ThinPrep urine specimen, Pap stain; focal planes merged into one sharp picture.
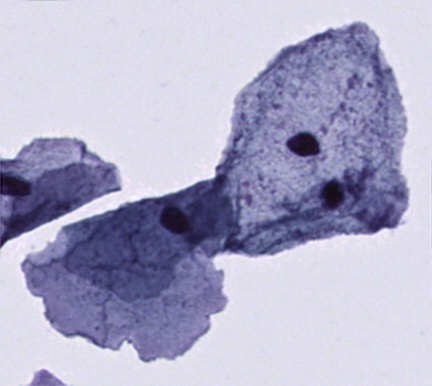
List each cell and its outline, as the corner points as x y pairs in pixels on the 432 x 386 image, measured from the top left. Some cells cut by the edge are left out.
1. Superficial squamous epithelial cell: [366 23 357 21 330 29 284 48 257 78 236 95 230 136 218 163 210 197 202 215 200 247 210 255 235 253 263 257 276 255 310 241 330 239 338 235 372 235 380 229 394 227 399 223 410 199 408 184 402 173 402 146 408 125 396 77 380 50 378 35]
2. Superficial squamous epithelial cell: [117 167 108 161 102 161 80 139 40 137 32 141 15 158 0 163 3 239 18 236 46 221 76 211 96 198 116 192 122 187 122 178]
3. Superficial squamous epithelial cell: [229 179 217 175 164 196 135 200 110 213 66 223 54 233 50 243 27 254 22 262 23 272 33 295 43 301 52 330 65 338 85 338 92 346 107 353 114 353 120 343 128 343 144 364 158 360 174 362 187 353 202 336 211 331 211 316 225 313 230 307 223 292 224 269 216 272 214 268 214 256 224 245 236 223 233 200 229 193]
In this view: 3 superficial squamous cells.